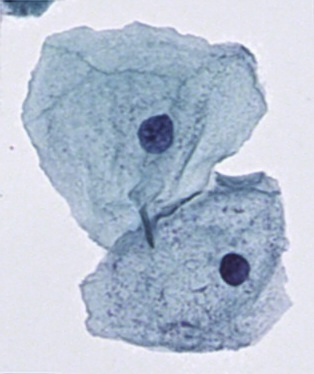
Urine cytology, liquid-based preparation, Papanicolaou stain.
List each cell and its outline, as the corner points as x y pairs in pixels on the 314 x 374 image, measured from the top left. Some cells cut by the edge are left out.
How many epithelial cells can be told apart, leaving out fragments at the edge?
Cells identified: 2 superficial squamous cells.
- [241 44 210 45 196 35 183 35 169 27 151 27 143 23 131 23 123 29 111 31 73 27 46 38 39 63 31 74 27 96 21 109 21 120 45 174 67 199 74 217 96 244 110 251 133 251 151 245 156 226 181 205 203 192 211 180 214 167 233 155 249 138 266 112 267 104 257 78 255 58]: superficial squamous cell
- [279 183 265 173 249 173 238 177 216 173 207 190 177 203 151 203 145 211 145 227 123 235 96 270 82 281 79 288 87 308 87 331 94 337 175 353 235 351 257 343 291 307 291 297 285 289 287 274 281 262 283 253 289 249 289 239]: superficial squamous cell